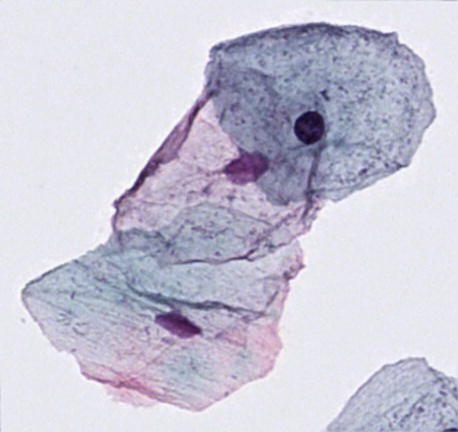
ThinPrep urine specimen, Pap stain; focal planes merged into one sharp picture.
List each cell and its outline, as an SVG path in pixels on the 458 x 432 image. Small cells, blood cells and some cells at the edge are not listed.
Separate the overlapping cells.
3 superficial squamous cells.
- d="M398 29L387 34L378 29L344 23L312 22L258 29L219 40L212 45L210 57L205 64V83L211 93L218 124L231 143L246 157L254 182L263 189L275 207L290 209L338 201L376 180L392 175L413 160L423 134L435 117L436 109L426 77L425 63L411 49L398 43Z": superficial squamous epithelial cell
- d="M318 96L293 78L254 71L240 64L230 63L226 52L217 49L212 56L204 88L183 112L174 129L146 162L126 193L113 200V230L119 247L126 251L149 254L161 271L182 262L254 263L262 256L283 248L290 240L305 235L318 219L317 210L324 208L327 202L325 180L319 163L329 126L324 104Z": superficial squamous epithelial cell
- d="M297 239L279 226L218 204L204 202L187 209L165 232L141 228L119 230L109 241L93 248L85 256L51 269L27 284L21 292L24 307L36 319L52 345L73 355L82 375L91 382L103 385L113 400L135 408L173 404L186 410L202 412L214 403L227 399L247 382L264 378L273 371L283 349L279 320L289 295V286L305 268V256Z": superficial squamous epithelial cell